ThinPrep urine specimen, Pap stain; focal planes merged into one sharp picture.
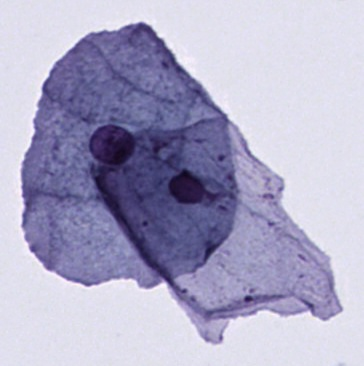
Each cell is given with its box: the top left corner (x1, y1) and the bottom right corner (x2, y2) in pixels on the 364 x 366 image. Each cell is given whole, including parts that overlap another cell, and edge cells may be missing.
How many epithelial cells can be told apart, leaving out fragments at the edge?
Cells identified: 2 superficial squamous cells.
Superficial squamous cells: x1=22, y1=23, x2=238, y2=285; x1=96, y1=115, x2=342, y2=345